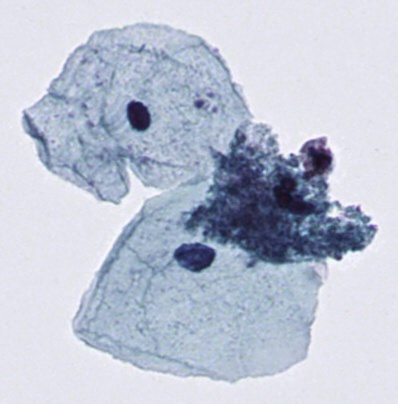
Urine cytology, liquid-based preparation, Papanicolaou stain.
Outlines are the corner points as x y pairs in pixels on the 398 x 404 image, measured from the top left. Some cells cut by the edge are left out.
Superficial squamous cell at [196 34 182 32 163 24 144 22 92 33 88 41 68 58 60 74 49 84 45 96 23 112 23 130 35 141 37 156 44 166 57 177 87 190 98 200 113 204 125 199 131 190 130 168 141 182 158 190 206 182 212 174 215 177 226 174 233 159 241 151 246 134 253 128 253 121 243 92 233 82 223 56]
Superficial squamous cell at [325 256 295 232 288 216 272 203 263 185 235 184 222 175 216 175 215 182 212 184 182 184 167 193 149 198 138 215 128 223 81 299 71 324 73 334 95 350 129 362 141 370 165 372 180 378 203 376 220 382 237 382 248 376 278 374 304 360 309 354 311 328 317 316 317 295 327 278]
In this view: 2 superficial squamous cells.